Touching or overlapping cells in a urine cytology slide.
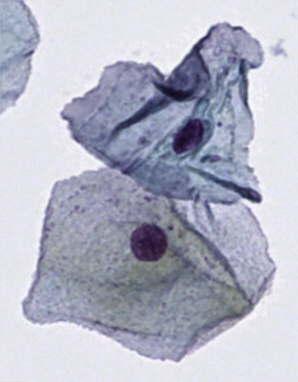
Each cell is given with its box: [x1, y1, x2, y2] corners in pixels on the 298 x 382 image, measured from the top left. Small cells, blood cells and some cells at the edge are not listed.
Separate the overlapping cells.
2 superficial squamous cells.
Superficial squamous cell at [61, 23, 263, 205]
Superficial squamous cell at [23, 159, 277, 361]